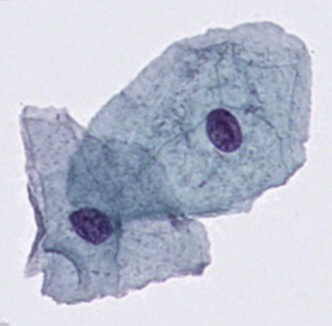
Urine cytology, liquid-based preparation, Papanicolaou stain.
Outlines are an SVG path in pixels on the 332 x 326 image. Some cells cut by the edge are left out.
Superficial squamous cell at d="M306 46L300 39L272 21L243 23L231 29H209L202 35L174 42L92 117L88 133L68 167V193L71 199L83 210L118 223H131L139 219H162L172 215L205 219L232 213H248L262 193L284 184L306 161V141L310 135L312 61Z"
Superficial squamous cell at d="M25 107L20 116V133L26 150L28 199L36 216V237L24 265V275H40L43 294L65 305L86 303L106 295L120 299L134 289L172 277H198L210 265V243L205 227L193 217L184 215L179 209L165 171L153 154L138 145H128L92 135L81 128L64 109Z"
Cells identified: 2 superficial squamous cells.